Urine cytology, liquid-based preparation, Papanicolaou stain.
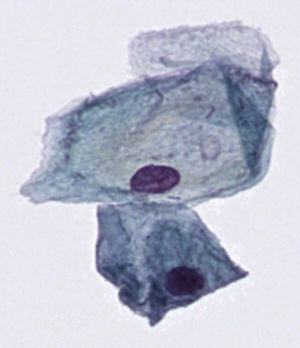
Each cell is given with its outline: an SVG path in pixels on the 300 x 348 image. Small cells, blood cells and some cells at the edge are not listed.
1. Superficial squamous cell: d="M282 55L279 43L271 32L237 22L150 28L133 36L129 43V59L137 72L155 80L169 91L213 103H240L255 99L280 70Z"
2. Superficial squamous cell: d="M279 79L276 76L262 75L241 63L212 62L171 75L136 79L83 94L66 103L50 118L30 178L27 198L35 203L55 200L113 201L151 207L198 208L195 203L200 201L222 200L244 193L259 184L272 166L276 145L274 116L278 102Z"
3. Superficial squamous cell: d="M96 212V270L104 280L118 287V298L125 307L154 326L168 311L193 304L202 296L247 276L248 272L228 256L219 239L195 210L186 204L132 200L124 204H102Z"
Cells identified: 3 superficial squamous cells.